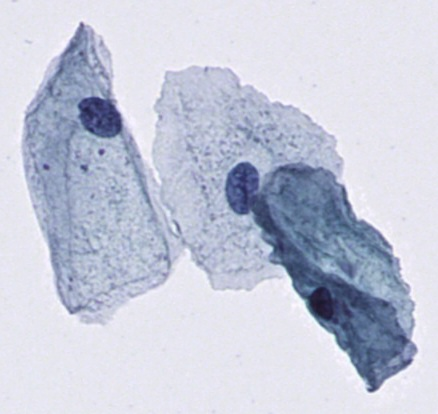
ThinPrep urine specimen, Pap stain; focal planes merged into one sharp picture.
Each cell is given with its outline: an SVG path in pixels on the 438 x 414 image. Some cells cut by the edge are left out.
Superficial squamous epithelial cell at d="M171 71L165 74L163 88L155 104L157 123L151 147V158L160 179L157 193L159 202L167 212L174 235L189 250L195 265L207 273L212 287L219 291H248L265 279L281 276L285 271V260L291 247V197L302 189H313L321 193L329 190L339 180L343 162L337 155L334 138L296 108L283 103H273L257 89L240 84L231 69L195 65L181 71Z"
Superficial squamous epithelial cell at d="M83 23L71 39L69 47L49 63L45 79L25 113L21 155L33 209L40 229L49 243L57 295L63 305L85 324L104 325L111 321L121 306L161 286L169 279L176 261L185 250V243L165 215L155 189L153 171L142 157L117 107L108 48L101 37Z"
Superficial squamous epithelial cell at d="M275 167L260 181L250 200L249 211L255 225L270 247L274 261L288 273L294 290L303 297L311 315L336 337L339 347L346 352L360 373L365 387L370 391H377L391 375L403 371L417 355V345L411 341L415 325V305L411 300V289L401 275V264L389 241L355 215L347 192L335 174L306 163H288Z"
3 superficial squamous cells.